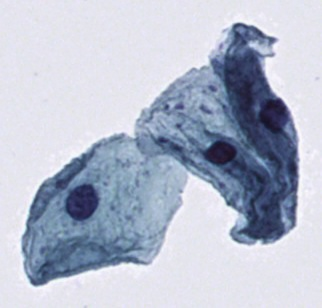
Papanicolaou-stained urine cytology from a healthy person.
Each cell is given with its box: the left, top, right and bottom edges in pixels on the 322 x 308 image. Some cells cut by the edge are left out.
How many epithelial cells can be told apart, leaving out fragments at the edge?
In this view: 3 superficial squamous cells.
- left=222, top=22, right=298, bottom=221: superficial squamous cell
- left=134, top=26, right=299, bottom=244: superficial squamous cell
- left=21, top=134, right=187, bottom=286: superficial squamous cell